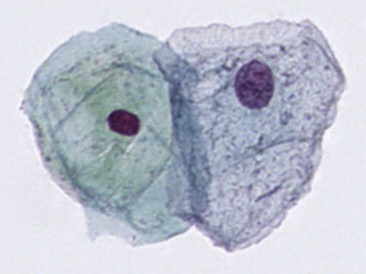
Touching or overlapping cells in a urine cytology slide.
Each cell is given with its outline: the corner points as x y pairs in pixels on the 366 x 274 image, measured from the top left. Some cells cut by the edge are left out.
1. Superficial squamous epithelial cell: [311 21 277 19 251 23 245 27 229 27 221 23 204 27 182 27 175 30 155 54 155 65 169 88 173 148 185 174 185 211 196 228 224 251 242 251 270 236 283 223 290 209 313 187 313 177 323 157 323 136 336 119 337 103 345 91 345 77 328 41]
2. Superficial squamous epithelial cell: [111 23 98 31 78 33 52 52 35 71 31 84 25 91 21 109 33 126 37 148 46 170 60 188 79 201 85 209 88 235 91 238 113 235 121 237 131 245 150 245 182 234 195 225 197 217 204 210 209 190 207 140 201 127 197 105 191 97 195 85 193 67 167 43 161 43 148 33 141 33 122 23]
In this view: 2 superficial squamous cells.